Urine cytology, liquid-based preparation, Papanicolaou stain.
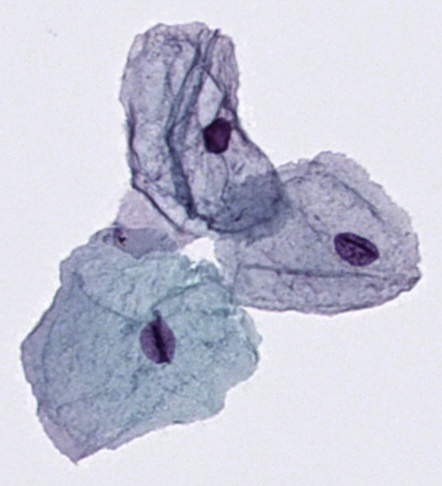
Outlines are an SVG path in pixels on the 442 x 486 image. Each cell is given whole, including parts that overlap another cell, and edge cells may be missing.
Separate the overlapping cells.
In this view: 3 superficial squamous cells.
Superficial squamous cell at d="M205 23L162 25L137 34L122 67L121 107L127 121L128 163L133 177L121 197L112 236L114 244L131 253L135 259L152 250L174 252L203 238L214 243L229 242L247 247L272 234L282 224L283 218H291L294 213V207L285 195V185L277 176L269 156L239 124L237 56L234 42L228 35L221 34L220 29L212 30Z"
Superficial squamous cell at d="M419 237L406 212L390 200L382 186L376 184L359 163L335 151H325L313 159L286 163L232 188L224 198L215 220L213 233L216 240L213 251L229 294L239 306L270 313L300 311L338 315L383 305L413 289L421 279Z"
Superficial squamous cell at d="M215 263H193L179 247L172 246L155 234L122 225H111L98 231L89 243L77 247L59 268L61 283L52 305L24 339L21 359L25 379L36 395L37 417L53 445L70 460L80 461L95 451L119 448L135 437L168 425L193 423L212 417L222 411L229 389L252 376L259 365L261 336L250 314L232 299Z"